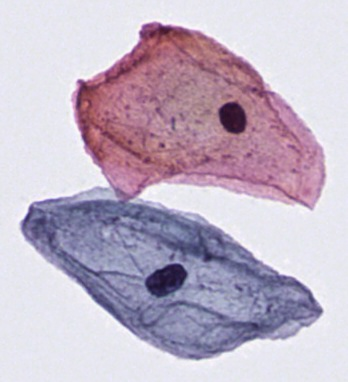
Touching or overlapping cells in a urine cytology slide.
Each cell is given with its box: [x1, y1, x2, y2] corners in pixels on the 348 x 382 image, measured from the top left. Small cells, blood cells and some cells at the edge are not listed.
Superficial squamous epithelial cell at [72, 21, 326, 209]
Superficial squamous epithelial cell at [20, 187, 322, 361]
2 superficial squamous cells.